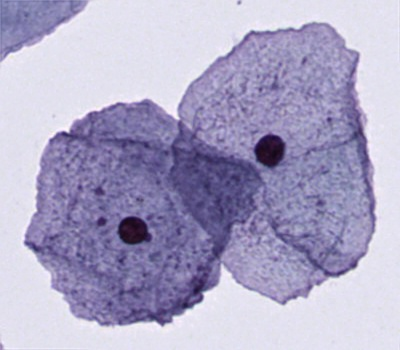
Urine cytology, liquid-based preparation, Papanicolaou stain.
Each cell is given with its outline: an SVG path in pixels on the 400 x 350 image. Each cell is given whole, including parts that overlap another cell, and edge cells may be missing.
1. Superficial squamous epithelial cell: d="M328 23H308L299 29L250 31L233 50L214 61L189 85L176 111L179 125L172 145L170 172L175 192L191 216L218 241L220 259L234 281L276 303H288L297 297H303L324 279L352 271L368 253L370 239L376 227L374 169L368 157L364 131L366 117L356 93V71L360 55L348 48L336 29Z"
2. Superficial squamous epithelial cell: d="M152 99L136 103H115L76 119L69 130L56 133L48 141L40 157V171L36 178V211L26 229L24 243L43 267L51 272L53 287L63 295L78 319L101 325H132L147 321L161 325L170 323L199 304L204 294L219 281L220 262L231 230L256 208L260 192V176L256 168L246 161L229 157L204 144Z"
In this view: 2 superficial squamous cells.